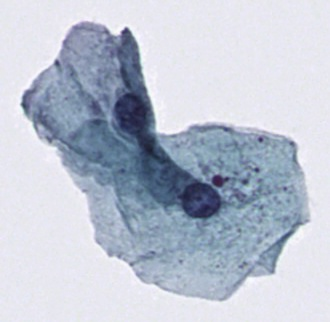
ThinPrep urine specimen, Pap stain; focal planes merged into one sharp picture.
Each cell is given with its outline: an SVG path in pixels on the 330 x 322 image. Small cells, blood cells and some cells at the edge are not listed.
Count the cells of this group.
In this view: 2 superficial squamous cells.
Superficial squamous epithelial cell at d="M76 23L65 39L61 54L32 79L24 92L21 105L27 120L35 125L38 137L57 148L66 168L92 178L99 185L110 187L117 197L145 209L175 215L187 209L193 199L209 194L210 189L180 169L159 144L156 112L143 76L139 58L140 48L132 32L126 28L118 32L105 25L87 21Z"
Superficial squamous epithelial cell at d="M59 147L63 165L77 187L89 198L95 239L102 250L111 257L128 262L143 282L170 293L213 301L227 300L247 277L271 275L291 235L300 226L311 221L305 175L299 163L297 143L287 136L215 121L193 125L174 135H131L103 122L91 121Z"